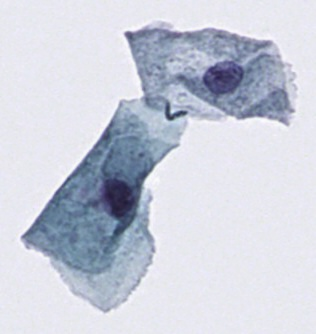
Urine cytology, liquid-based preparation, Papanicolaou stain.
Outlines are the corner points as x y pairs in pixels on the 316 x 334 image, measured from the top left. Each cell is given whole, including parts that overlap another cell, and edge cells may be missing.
Superficial squamous cell at [125 35 145 97 166 117 190 117 207 121 226 115 236 119 262 117 290 125 293 121 297 92 296 73 282 59 275 43 222 29 177 31 164 21 156 21]
Superficial squamous cell at [162 99 124 99 98 143 62 183 22 237 22 244 26 249 40 251 49 258 72 293 103 312 113 310 129 298 145 275 156 251 154 237 150 232 150 196 144 188 144 182 156 163 177 148 186 129 185 116 174 111]
2 superficial squamous cells.